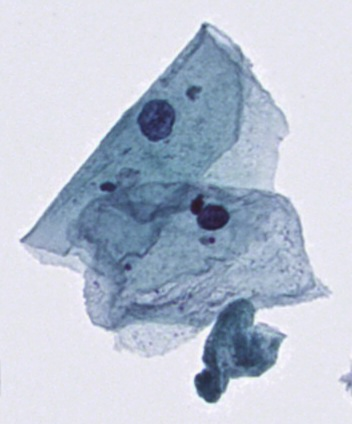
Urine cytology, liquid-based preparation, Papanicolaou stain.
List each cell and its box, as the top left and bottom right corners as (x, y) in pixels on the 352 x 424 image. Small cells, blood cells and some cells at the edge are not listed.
Superficial squamous cells: (22, 24), (288, 282); (80, 184), (330, 358); (202, 300), (284, 382)
In this view: 3 superficial squamous cells.